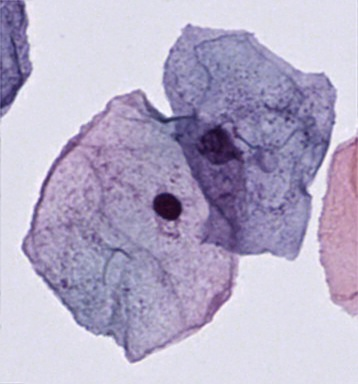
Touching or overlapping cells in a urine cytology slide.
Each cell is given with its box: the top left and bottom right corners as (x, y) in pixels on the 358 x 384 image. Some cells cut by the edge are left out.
1. Superficial squamous cell: (163, 24), (336, 260)
2. Superficial squamous cell: (21, 90), (247, 362)
Cells identified: 2 superficial squamous cells.